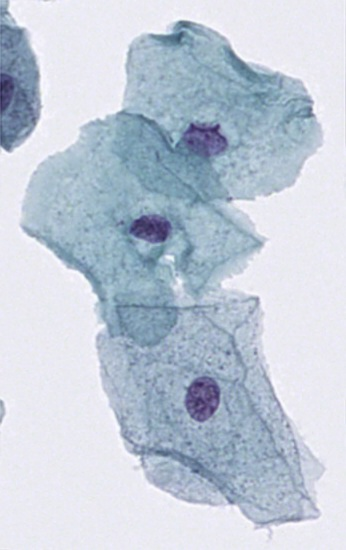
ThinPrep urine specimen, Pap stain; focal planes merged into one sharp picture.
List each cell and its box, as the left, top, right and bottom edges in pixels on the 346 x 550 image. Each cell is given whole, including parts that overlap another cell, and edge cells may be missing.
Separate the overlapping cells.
Cells identified: 3 superficial squamous cells.
- left=114, top=21, right=323, bottom=203: superficial squamous epithelial cell
- left=19, top=111, right=265, bottom=345: superficial squamous epithelial cell
- left=95, top=287, right=324, bottom=527: superficial squamous epithelial cell